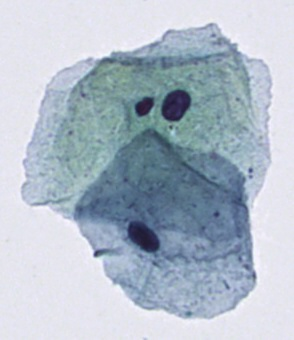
Urine cytology, liquid-based preparation, Papanicolaou stain.
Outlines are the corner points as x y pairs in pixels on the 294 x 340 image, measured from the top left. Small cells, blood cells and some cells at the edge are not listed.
Superficial squamous cell at [269 69 257 58 243 56 215 24 186 30 169 30 161 40 143 48 115 52 100 60 84 60 66 68 53 78 43 98 35 132 25 151 25 184 21 188 21 195 28 204 51 206 57 214 78 222 99 220 116 226 140 224 167 236 221 237 244 218 247 206 257 196 269 168]
Superficial squamous cell at [145 132 124 145 108 169 85 192 75 212 79 230 91 242 94 254 101 258 105 274 117 282 137 306 147 310 165 311 181 318 214 318 236 307 257 282 253 266 249 208 241 192 239 178 234 167 217 156 189 152 173 144 163 134]
In this view: 2 superficial squamous cells.